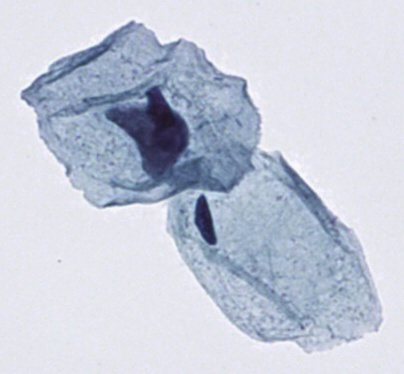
Touching or overlapping cells in a urine cytology slide.
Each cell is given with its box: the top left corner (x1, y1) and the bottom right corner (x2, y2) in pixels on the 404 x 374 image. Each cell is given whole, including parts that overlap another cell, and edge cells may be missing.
Superficial squamous cells: x1=22, y1=23, x2=260, y2=207; x1=103, y1=102, x2=191, y2=181; x1=166, y1=149, x2=382, y2=353
In this view: 3 superficial squamous cells.